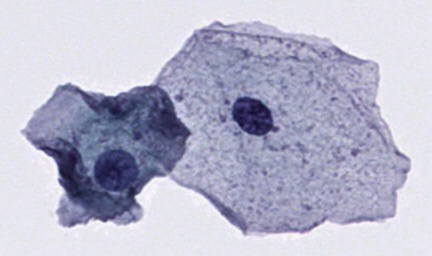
Urine cytology, liquid-based preparation, Papanicolaou stain.
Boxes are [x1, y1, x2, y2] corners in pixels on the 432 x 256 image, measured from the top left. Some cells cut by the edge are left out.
Superficial squamous cells: [142, 22, 411, 236]; [22, 84, 188, 228]
2 superficial squamous cells.